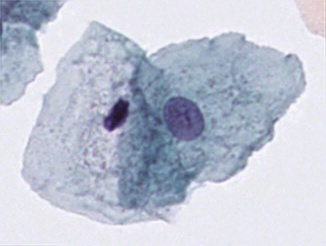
Papanicolaou-stained urine cytology from a healthy person.
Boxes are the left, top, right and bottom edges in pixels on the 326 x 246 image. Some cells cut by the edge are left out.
Superficial squamous cells: left=115, top=31, right=307, bottom=213; left=21, top=21, right=195, bottom=225
Cells identified: 2 superficial squamous cells.